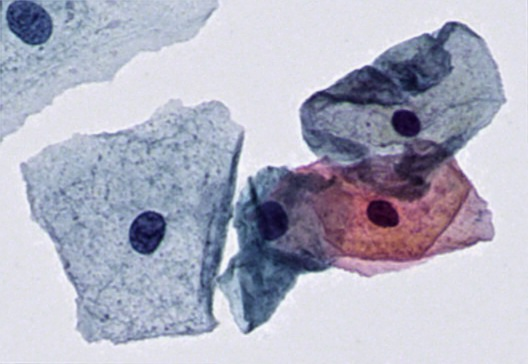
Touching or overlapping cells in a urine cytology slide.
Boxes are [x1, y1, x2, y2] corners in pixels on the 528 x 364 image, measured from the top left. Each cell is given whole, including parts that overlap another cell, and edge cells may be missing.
Superficial squamous cells: [298, 22, 506, 198]; [303, 146, 494, 276]; [20, 100, 244, 344]; [234, 160, 354, 274]; [218, 248, 300, 332]
5 superficial squamous cells.